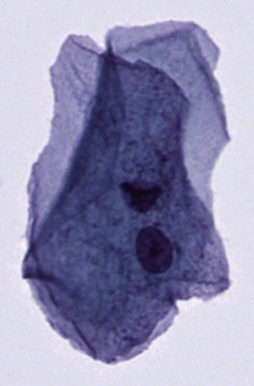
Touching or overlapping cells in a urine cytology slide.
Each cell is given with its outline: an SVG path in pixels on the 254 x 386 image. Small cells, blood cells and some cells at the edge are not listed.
1. Superficial squamous epithelial cell: d="M205 25L187 17L175 16L113 25L107 29L84 124L65 179L49 213L16 269L24 280L41 288L67 292L80 298H124L131 303L193 306L215 295L225 276L222 237L213 226L212 168L219 151L229 138L230 129L216 73L218 49Z"
2. Superficial squamous epithelial cell: d="M80 33L62 42L47 70L51 100L50 122L43 146L30 169L25 216L26 246L20 280L51 334L79 360L93 363H123L137 358L157 342L175 317L176 306L180 300L207 298L227 289L231 280V268L213 209L198 188L189 166L185 139L189 92L181 74L176 68L139 56L99 32Z"
2 superficial squamous cells.